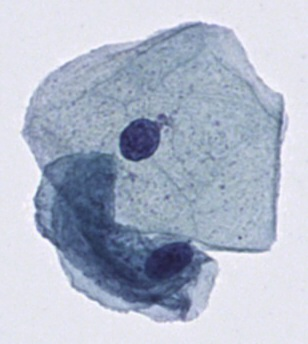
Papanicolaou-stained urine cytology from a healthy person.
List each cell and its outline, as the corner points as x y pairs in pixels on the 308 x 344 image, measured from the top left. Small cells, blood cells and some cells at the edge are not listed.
1. Superficial squamous cell: [233 31 217 24 188 22 160 30 139 42 102 46 70 60 44 78 30 100 22 126 22 138 37 160 43 175 43 184 54 194 54 219 62 237 99 246 106 241 115 227 123 226 153 240 184 240 211 252 262 254 272 248 276 239 276 206 280 192 280 150 288 125 284 99 269 89 254 72 242 44]
2. Superficial squamous cell: [44 166 40 188 34 196 36 227 39 233 56 247 60 266 77 291 114 312 140 312 155 322 192 322 206 310 220 270 217 262 189 238 167 232 150 232 117 219 118 164 108 154 66 154 58 156]
Cells identified: 2 superficial squamous cells.